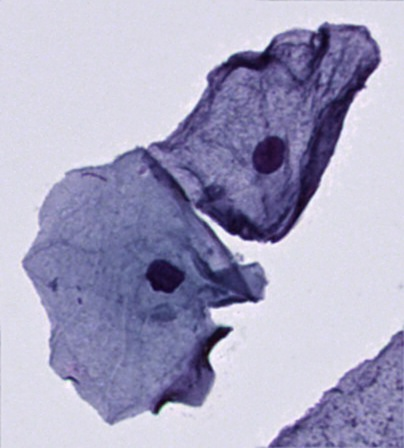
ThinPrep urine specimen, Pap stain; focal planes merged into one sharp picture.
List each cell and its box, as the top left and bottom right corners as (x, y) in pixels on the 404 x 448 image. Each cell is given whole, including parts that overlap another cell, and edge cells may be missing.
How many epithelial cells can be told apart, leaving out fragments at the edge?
In this view: 2 superficial squamous cells.
- (146, 22), (380, 242): superficial squamous cell
- (22, 148), (268, 424): superficial squamous cell